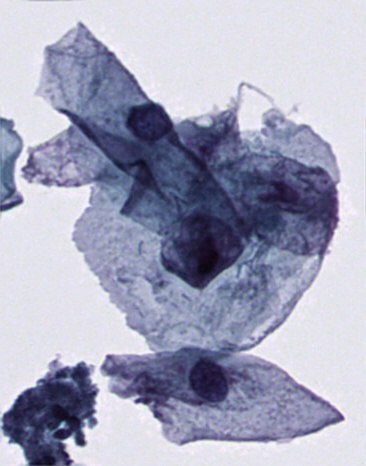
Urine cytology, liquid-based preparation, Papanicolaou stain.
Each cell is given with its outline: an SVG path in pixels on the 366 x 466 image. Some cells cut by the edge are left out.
Superficial squamous cell at d="M44 49L38 95L75 123V129L111 164L127 173L138 185L168 187L183 194L194 205L202 207L211 203L213 196L220 190L207 165L189 147L167 112L149 99L137 79L88 30L86 24H76L69 33Z"
Superficial squamous cell at d="M218 165V189L235 220L243 229L268 244L301 256L323 257L328 252L337 231L339 192L335 179L327 168L311 160L275 153H251L222 161Z"
Superficial squamous cell at d="M311 127L286 122L271 131L243 133L236 125L230 124L225 137V151L211 165L203 163L181 145L177 156L171 162L156 165L138 154L115 151L108 140L87 128L108 153L112 166L94 183L91 204L75 224L73 241L83 251L90 270L96 274L112 301L125 313L128 325L133 331L143 335L154 352L200 351L228 355L249 351L285 323L315 280L339 221V169L331 147Z"
Urothelial cell at d="M189 203L181 207L169 220L160 240L163 264L175 280L203 293L239 264L247 251V243L230 220L199 204Z"
Superficial squamous cell at d="M101 368L108 377L109 387L113 392L149 407L160 422L166 439L180 445L201 439L285 443L321 431L343 419L342 412L298 384L281 368L270 361L251 355L183 347L177 351L154 355H111L103 361Z"
4 superficial squamous cells and 1 urothelial cell.